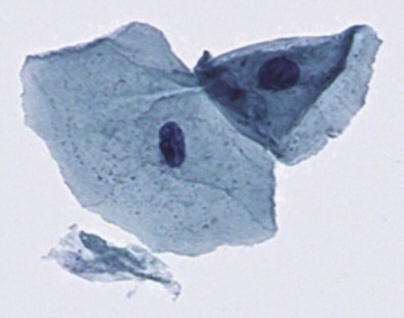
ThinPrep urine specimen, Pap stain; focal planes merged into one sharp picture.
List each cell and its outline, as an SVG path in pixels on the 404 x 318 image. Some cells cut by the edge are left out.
1. Superficial squamous cell: d="M380 39L373 29L366 25H354L336 35L272 39L240 47L216 57L206 55L196 63L194 73L200 87L235 128L266 147L278 160L287 165H295L323 150L326 141L340 135L350 119L359 112L366 101L374 57L380 49Z"
2. Superficial squamous cell: d="M26 59L20 74L25 123L48 144L66 185L85 208L134 233L155 253H177L197 257L220 245H253L274 235L276 163L262 107L250 91L226 75L212 70L209 56L204 55L195 69L190 71L173 53L157 28L134 21L125 24L108 37H101L84 45L37 53Z"
In this view: 2 superficial squamous cells.